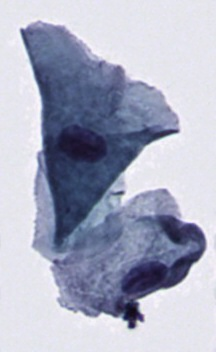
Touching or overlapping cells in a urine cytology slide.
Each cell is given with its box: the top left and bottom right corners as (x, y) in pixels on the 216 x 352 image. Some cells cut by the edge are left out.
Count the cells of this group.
In this view: 2 superficial squamous cells.
1. Superficial squamous epithelial cell: (22, 22), (180, 260)
2. Superficial squamous epithelial cell: (52, 188), (208, 328)